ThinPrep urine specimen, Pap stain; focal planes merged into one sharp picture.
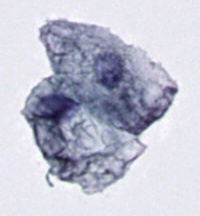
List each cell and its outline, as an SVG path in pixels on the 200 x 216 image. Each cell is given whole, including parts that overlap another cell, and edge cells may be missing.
1. Superficial squamous epithelial cell: d="M40 28V40L56 78L97 122L131 134H141L168 110L178 91L177 84L162 66L152 61L140 48L122 41L102 26L52 20Z"
2. Superficial squamous epithelial cell: d="M53 74L40 80L33 87L22 114L32 128L36 145L50 164V180L74 182L86 194H98L119 181L132 162L146 152V145L139 137L144 124L90 84H84L65 74Z"
In this view: 2 superficial squamous cells.